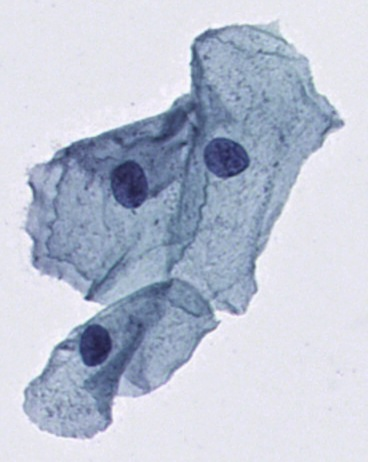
ThinPrep urine specimen, Pap stain; focal planes merged into one sharp picture.
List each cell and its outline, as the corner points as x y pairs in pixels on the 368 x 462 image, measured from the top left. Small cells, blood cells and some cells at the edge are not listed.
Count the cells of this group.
Cells identified: 3 superficial squamous cells.
- [276 22 209 29 198 36 192 45 192 93 188 97 190 119 182 138 170 149 167 156 168 167 176 179 176 196 166 221 161 244 168 261 168 275 165 279 168 291 174 299 190 309 214 309 229 315 245 314 258 289 254 273 256 259 270 239 270 233 288 201 301 165 321 147 330 133 344 126 344 120 336 109 315 89 310 63 282 37]: superficial squamous cell
- [209 104 194 92 182 95 162 115 118 127 98 137 84 139 58 152 50 160 33 166 28 172 32 200 24 221 24 227 34 241 30 253 33 266 50 277 70 283 84 299 94 303 112 303 135 292 144 284 144 281 137 279 136 273 145 263 154 265 155 277 158 280 169 280 176 261 188 249 202 223 208 180 202 152 210 137]: superficial squamous cell
- [213 325 204 328 193 320 178 317 176 312 184 305 171 283 142 287 106 306 71 330 57 344 43 372 26 387 24 411 32 423 46 433 74 439 92 439 110 427 113 403 118 395 138 397 166 382 190 359 200 339 214 329]: superficial squamous cell